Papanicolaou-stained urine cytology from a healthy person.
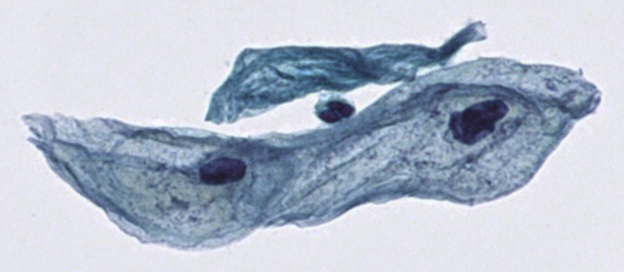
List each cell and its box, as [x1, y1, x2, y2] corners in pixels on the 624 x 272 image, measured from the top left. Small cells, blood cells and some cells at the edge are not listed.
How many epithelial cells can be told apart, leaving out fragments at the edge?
2 superficial squamous cells.
Superficial squamous cells: [276, 58, 600, 228]; [24, 114, 296, 250]